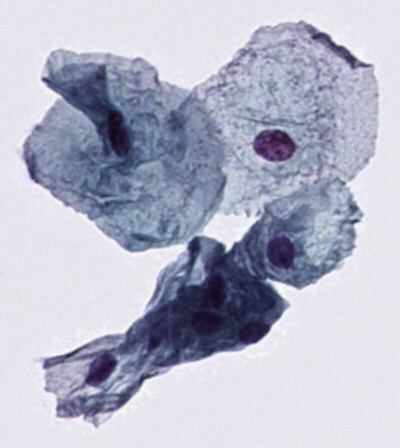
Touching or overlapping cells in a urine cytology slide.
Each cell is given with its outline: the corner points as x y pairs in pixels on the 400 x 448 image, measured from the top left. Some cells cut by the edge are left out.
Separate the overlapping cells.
Cells identified: 4 superficial squamous cells.
- [306 22 284 22 258 29 229 63 192 90 174 116 172 130 162 150 162 161 174 178 225 214 246 220 268 220 288 226 320 191 353 179 374 156 378 133 378 84 374 68 360 62 353 53 332 41 328 34]: superficial squamous epithelial cell
- [51 53 44 64 42 79 60 100 35 127 22 149 22 158 35 183 74 210 90 216 101 231 116 240 122 248 132 252 184 243 198 234 220 207 226 187 222 167 226 148 207 105 183 88 160 80 156 68 142 58 122 58 112 54 76 54 70 50]: superficial squamous epithelial cell
- [348 186 338 178 329 176 309 182 286 198 270 204 259 221 234 247 248 270 258 278 281 282 297 289 305 288 338 270 352 253 356 244 356 228 364 217]: superficial squamous epithelial cell
- [203 281 187 286 163 303 140 313 122 330 87 336 57 356 38 357 42 372 41 383 53 396 58 416 78 417 90 426 101 426 108 430 102 425 103 421 113 416 136 392 143 392 162 367 192 339 209 297 209 290]: superficial squamous epithelial cell